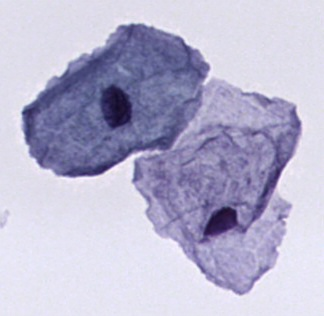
Papanicolaou-stained urine cytology from a healthy person.
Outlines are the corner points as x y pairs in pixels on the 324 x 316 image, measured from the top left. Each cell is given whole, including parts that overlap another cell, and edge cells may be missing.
Superficial squamous cell at [201 53 180 37 144 24 126 24 116 28 104 46 82 54 70 62 65 72 47 83 34 102 25 108 22 114 22 131 28 150 42 167 60 176 74 177 97 176 140 150 170 148 202 106 202 84 210 67]
Superficial squamous cell at [212 78 185 102 170 132 157 145 134 160 132 180 136 190 148 203 146 217 157 234 181 245 192 262 213 284 244 296 278 260 278 248 285 236 286 222 292 207 287 199 276 194 276 183 281 170 298 146 302 124 292 103 281 98 269 98 258 92 245 92 228 82]
In this view: 2 superficial squamous cells.